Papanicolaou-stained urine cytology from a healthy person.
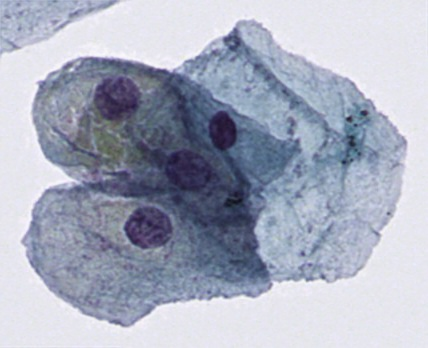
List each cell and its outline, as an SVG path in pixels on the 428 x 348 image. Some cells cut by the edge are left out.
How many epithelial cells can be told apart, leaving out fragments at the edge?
In this view: 4 superficial squamous cells.
Superficial squamous epithelial cell at d="M38 86L32 104V122L36 127L40 148L49 161L72 179L116 196H159L168 185V174L195 146L201 145L216 159L224 179L231 187L244 190L247 186L246 173L241 163L214 142L208 133L206 99L175 74L134 60L86 56L67 62L46 76Z"
Superficial squamous epithelial cell at d="M238 22L229 35L212 41L199 55L179 65L176 71L166 75L156 86L149 102L128 128V168L122 183L139 197L160 200L172 207L240 269L261 274L271 282H337L360 271L367 262L385 226L396 212L402 192L407 142L352 80L282 49L262 24L252 20Z"
Superficial squamous epithelial cell at d="M164 72L158 77L144 106L137 111L127 127L123 170L90 184L112 196H137L162 202L204 235L223 244L242 267L264 274L270 280L269 271L258 253L254 238L258 211L256 201L260 188L280 176L289 166L295 154L294 144L291 140L270 132L259 122L222 107L200 85L178 74Z"
Superficial squamous epithelial cell at d="M22 240L29 263L54 294L87 316L126 328L149 315L160 304L184 300L258 296L269 289L272 283L254 239V208L250 202L248 184L243 175L227 160L224 176L200 190L187 192L157 182L153 177L152 166L141 148L133 147L132 166L129 170L100 182H68L47 189L35 203L30 229Z"